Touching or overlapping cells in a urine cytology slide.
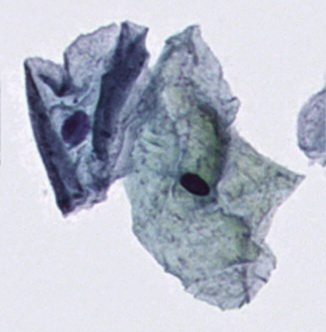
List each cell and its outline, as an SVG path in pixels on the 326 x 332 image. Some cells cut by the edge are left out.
1. Superficial squamous epithelial cell: d="M138 22L106 24L82 35L64 50L61 66L36 57L27 59L23 64L29 115L37 146L49 174L57 206L67 216L107 198L112 184L132 168L143 134L162 122L167 114L163 87L149 68L147 28Z"
2. Superficial squamous epithelial cell: d="M190 24L166 38L155 61L131 95L120 138V175L129 193V222L136 242L163 262L187 291L226 311L237 310L257 298L274 276L279 260L268 247L267 236L280 209L303 184L306 176L290 171L254 149L239 136L236 125L239 99L223 72L221 62L200 36L199 27Z"
In this view: 2 superficial squamous cells.